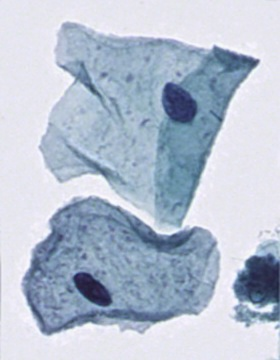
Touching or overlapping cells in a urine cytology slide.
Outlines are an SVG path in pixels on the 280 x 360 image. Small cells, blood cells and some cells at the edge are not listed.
1. Superficial squamous epithelial cell: d="M64 22L58 30L54 58L61 69L73 75L75 82L61 97L48 118V128L40 143L44 162L52 174L62 182L84 174H100L121 197L136 208L150 213L159 227L164 230L180 228L234 92L260 62L223 48L205 50L169 38L110 36L96 33L82 24Z"
2. Superficial squamous epithelial cell: d="M22 278L23 294L30 304L38 328L46 334H55L82 324L116 326L121 330L144 334L157 322L184 314H200L208 306L220 278V252L215 238L206 229L188 228L172 234H160L129 211L98 196H82L69 201L50 218V232L42 242L33 247L30 266Z"
2 superficial squamous cells.